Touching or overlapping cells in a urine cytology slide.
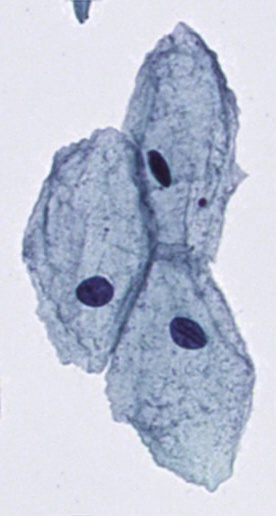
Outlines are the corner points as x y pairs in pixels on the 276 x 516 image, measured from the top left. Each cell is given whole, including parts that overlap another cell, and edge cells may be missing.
1. Superficial squamous cell: [180 24 153 47 138 70 122 132 130 147 130 174 138 190 138 207 150 238 151 258 170 260 192 268 208 268 218 253 224 229 226 204 246 176 243 169 236 165 234 141 240 124 240 111 236 96 226 81 215 52 189 25]
2. Superficial squamous cell: [112 128 94 130 86 139 66 145 55 153 52 169 42 184 22 242 22 260 38 297 36 312 46 326 58 359 63 364 74 364 92 374 100 374 106 370 115 346 144 292 150 267 158 256 159 248 150 206 152 182 142 152 123 133]
3. Superficial squamous cell: [153 242 150 245 145 270 122 302 118 334 110 355 110 366 106 371 104 391 110 403 112 418 116 422 128 423 136 428 138 436 159 467 172 471 190 484 214 492 234 472 234 461 242 434 252 414 256 368 246 342 238 331 228 300 211 276 209 266 184 246]
3 superficial squamous cells.